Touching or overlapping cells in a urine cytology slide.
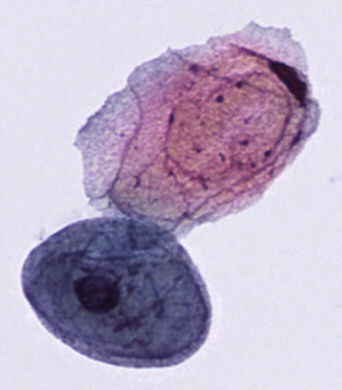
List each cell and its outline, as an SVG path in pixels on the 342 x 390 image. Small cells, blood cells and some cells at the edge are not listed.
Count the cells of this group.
2 superficial squamous cells.
- d="M288 29L261 27L250 23L236 33L213 37L203 45L187 49H169L158 58L135 68L127 85L112 94L80 129L75 145L83 159V187L87 197L97 211L127 224L132 247L146 249L163 237H179L199 223L211 222L244 211L262 198L271 183L301 153L303 145L317 129L321 107L311 95L305 53Z": superficial squamous epithelial cell
- d="M25 259L21 286L46 329L57 339L91 359L119 367H172L197 353L209 335L213 307L203 277L179 241L148 219L97 217L74 223L48 238Z": superficial squamous epithelial cell